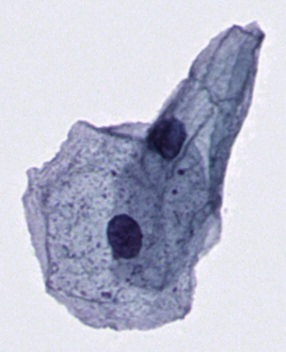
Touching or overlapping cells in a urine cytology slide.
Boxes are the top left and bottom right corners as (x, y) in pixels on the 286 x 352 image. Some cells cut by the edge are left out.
Superficial squamous cells: (107, 22), (265, 294); (23, 120), (219, 330)
In this view: 2 superficial squamous cells.